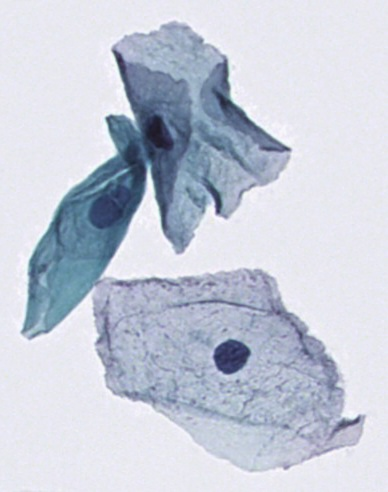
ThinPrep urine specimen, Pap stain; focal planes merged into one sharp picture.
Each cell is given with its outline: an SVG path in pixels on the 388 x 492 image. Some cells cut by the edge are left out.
- d="M173 20L166 22L152 34H132L121 39L113 46L112 54L148 153L162 230L180 254L191 243L195 230L210 207L218 216L230 217L249 189L264 186L277 178L288 164L292 152L286 144L261 130L230 100L228 60L224 54L206 43L189 26Z": superficial squamous cell
- d="M122 114H111L106 122L116 154L64 196L56 208L46 234L32 254L28 265V307L22 327L24 338H36L51 330L88 294L124 241L130 221L142 202L148 184L146 154L139 134L130 120Z": superficial squamous cell
- d="M96 284L92 295L98 330L94 347L104 366V382L107 387L126 400L144 402L184 428L201 447L214 456L224 458L248 472H267L272 468L294 467L330 450L348 448L362 438L364 418H348L344 413L346 394L339 368L326 354L321 341L308 332L306 324L296 314L286 310L280 300L275 280L264 271L241 268L218 274L134 280L106 276Z": superficial squamous cell
In this view: 3 superficial squamous cells.